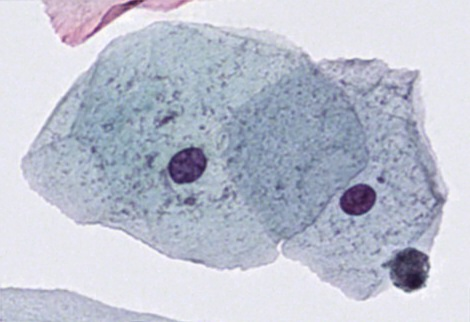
Touching or overlapping cells in a urine cytology slide.
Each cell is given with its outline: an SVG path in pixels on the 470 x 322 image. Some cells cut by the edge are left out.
1. Superficial squamous epithelial cell: d="M113 39L92 66L77 77L65 97L57 103L21 162L23 175L32 190L73 221L83 225L98 223L125 231L167 257L191 261L212 269H254L274 261L277 257L278 243L317 221L325 209L347 191L367 168L369 149L365 131L349 99L303 49L279 33L215 27L204 23L160 21L141 31Z"
2. Superficial squamous epithelial cell: d="M324 59L287 77L258 96L232 118L225 133V166L239 197L267 233L279 242L283 257L303 263L315 275L355 301H368L391 285L394 261L399 253L411 249L426 255L432 248L441 227L447 186L441 177L431 141L425 133V103L421 93L420 73L415 69H393L379 59Z"
In this view: 2 superficial squamous cells.